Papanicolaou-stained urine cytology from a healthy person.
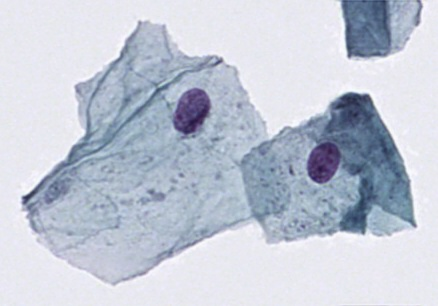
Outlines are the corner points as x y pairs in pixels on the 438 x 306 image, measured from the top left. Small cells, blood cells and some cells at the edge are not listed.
Superficial squamous cell at [158 23 141 23 127 39 120 57 110 67 119 81 115 106 105 110 90 108 81 113 85 135 69 155 21 202 29 225 42 245 68 264 85 269 103 282 113 285 146 274 161 261 174 257 211 235 265 220 283 207 287 197 283 153 276 141 269 138 267 125 245 93 236 68 217 55 186 56 176 48 167 29]
Superficial squamous cell at [367 93 345 93 335 97 321 114 296 127 285 127 274 138 257 145 244 157 241 163 241 179 246 201 253 211 254 219 259 221 263 237 268 244 278 245 309 237 326 237 343 231 355 235 369 233 375 237 387 237 415 227 413 193 405 165 393 137]
2 superficial squamous cells.